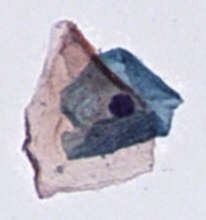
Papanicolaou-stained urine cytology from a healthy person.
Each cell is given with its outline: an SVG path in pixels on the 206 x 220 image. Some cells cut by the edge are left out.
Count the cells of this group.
2 superficial squamous cells.
1. Superficial squamous cell: d="M70 20H61L52 26L41 76L35 94L25 109V140L21 147L23 155L35 171L34 185L37 196L43 200L57 192H89L121 184L151 171L155 164V142L171 130L173 110L181 100L174 94L163 100H155L131 84L125 75L123 63L133 58L129 52L117 48L99 53L91 46L77 24Z"
2. Superficial squamous cell: d="M183 98L179 93L165 87L155 73L125 48L113 47L96 54L60 94L62 112L73 125L71 131H64L60 135L63 150L70 160H85L144 143L165 141L173 130L176 115L183 107Z"